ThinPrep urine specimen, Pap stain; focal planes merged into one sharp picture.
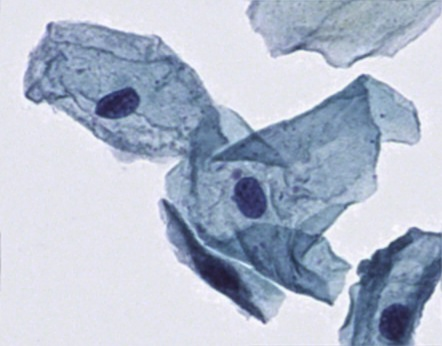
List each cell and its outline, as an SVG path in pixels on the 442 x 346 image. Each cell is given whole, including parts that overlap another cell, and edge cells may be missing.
- d="M27 62L24 87L30 98L36 103H46L52 112H65L77 124L85 127L117 162L131 164L203 161L226 143L219 128L216 106L195 69L176 57L164 40L102 24L54 22L41 34Z": superficial squamous cell
- d="M370 76H360L319 105L261 131L252 129L239 113L224 107L201 119L191 139L188 156L166 175L164 180L171 200L197 235L215 251L248 263L269 279L324 303H334L346 275L351 273V267L332 251L325 233L348 207L376 195L377 168L384 145L399 143L415 147L420 143L417 108L388 84Z": superficial squamous cell
- d="M160 199L157 204L158 216L176 260L260 323L273 317L283 301L280 288L248 264L206 246L175 204L168 199Z": superficial squamous cell
- d="M439 234L412 227L393 243L359 263L356 282L349 288L347 317L337 331V339L341 344H412L423 311L441 280Z": superficial squamous cell
4 superficial squamous cells.